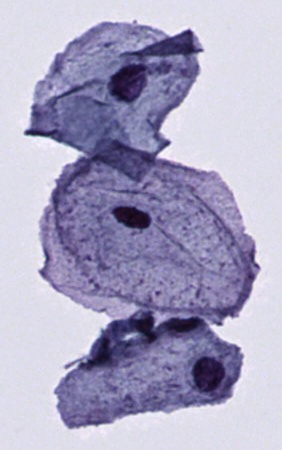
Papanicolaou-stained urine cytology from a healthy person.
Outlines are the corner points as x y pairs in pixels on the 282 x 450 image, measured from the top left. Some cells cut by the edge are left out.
- [101 23 71 42 56 56 35 91 36 102 31 110 26 132 27 135 50 138 79 149 127 182 136 184 145 179 156 155 169 143 159 131 165 117 183 102 199 73 197 53 201 44 193 31 184 31 168 37 154 27 139 23]: superficial squamous cell
- [64 167 39 219 39 238 45 255 41 275 51 287 77 304 107 313 115 319 133 319 140 313 155 311 182 317 200 317 209 324 218 325 241 312 260 266 255 259 255 243 245 233 233 194 219 174 185 167 169 159 157 159 149 153 129 147 123 139 116 137 106 139 96 150]: superficial squamous cell
- [241 347 219 339 207 321 197 315 167 318 157 327 153 313 146 310 136 312 127 320 110 324 95 341 90 354 72 365 55 391 57 409 67 426 80 429 115 422 138 413 171 413 186 407 226 403 233 396 243 371]: superficial squamous cell
Cells identified: 3 superficial squamous cells.